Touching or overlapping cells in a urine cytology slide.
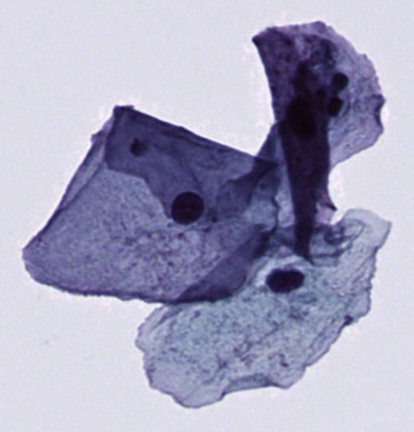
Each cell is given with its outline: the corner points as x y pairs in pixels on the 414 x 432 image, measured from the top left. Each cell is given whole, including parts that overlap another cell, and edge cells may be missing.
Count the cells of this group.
In this view: 3 superficial squamous cells.
- [318 21 298 26 271 26 253 37 253 44 267 73 273 109 285 142 287 160 293 172 303 178 326 178 335 162 341 162 365 150 383 134 381 110 385 105 385 98 374 66 368 57 357 53 342 35]: superficial squamous cell
- [119 104 113 109 103 128 92 137 89 154 74 174 50 220 23 248 24 266 39 283 78 296 113 296 121 300 143 300 176 306 230 296 251 278 264 257 277 244 285 241 293 226 289 215 287 180 282 159 264 153 249 156 203 139 187 128 173 126 147 116 133 106]: superficial squamous cell
- [390 224 369 210 353 208 347 210 335 222 313 218 299 223 287 232 255 234 222 259 207 276 187 286 175 299 155 309 145 318 137 330 135 345 145 358 143 368 149 386 169 395 184 408 198 410 233 392 255 388 291 388 297 384 307 368 333 346 343 329 361 319 370 310 377 253 391 233]: superficial squamous cell